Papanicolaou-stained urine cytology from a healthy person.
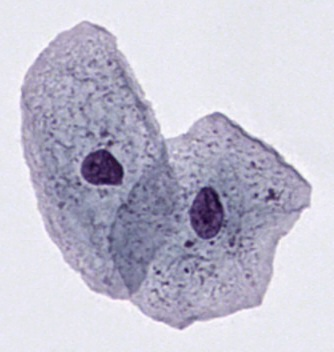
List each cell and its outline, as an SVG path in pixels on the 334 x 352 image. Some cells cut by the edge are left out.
1. Superficial squamous cell: d="M81 22L70 30L61 32L40 53L23 80L21 144L45 230L67 264L81 274L90 289L115 300H127L146 277L166 240L177 214L179 186L169 161L167 142L161 134L156 116L132 68L118 49L114 36L109 30L92 22Z"
2. Superficial squamous cell: d="M218 112L198 119L190 131L162 144L157 158L148 165L130 192L111 230L113 263L130 298L146 316L177 330H185L193 322L228 316L261 304L272 278L275 248L311 204V184L279 152Z"
Cells identified: 2 superficial squamous cells.